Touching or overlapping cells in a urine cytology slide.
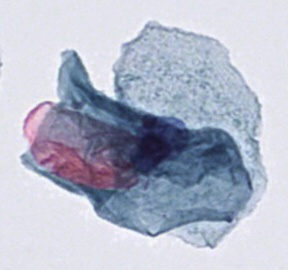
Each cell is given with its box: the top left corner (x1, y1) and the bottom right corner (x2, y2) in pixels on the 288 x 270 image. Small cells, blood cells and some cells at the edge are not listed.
Superficial squamous cells: x1=105, y1=24, x2=265, y2=187; x1=21, y1=51, x2=268, y2=249
Cells identified: 2 superficial squamous cells.